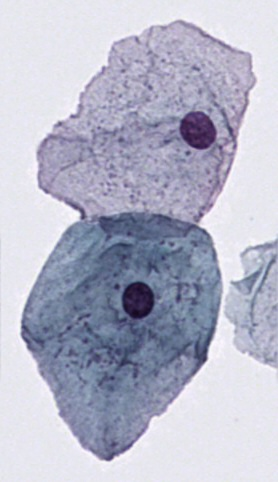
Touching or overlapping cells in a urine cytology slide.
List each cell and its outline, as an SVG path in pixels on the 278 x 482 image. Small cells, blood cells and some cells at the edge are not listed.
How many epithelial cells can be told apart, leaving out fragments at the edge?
Cells identified: 2 superficial squamous cells.
1. Superficial squamous epithelial cell: d="M188 21L155 25L141 34L114 42L109 49L107 63L84 88L72 116L58 122L37 147V184L40 189L74 208L85 221L96 223L116 239L168 241L192 229L209 213L217 201L235 158L237 134L247 110V93L255 84L253 60L248 52L209 36Z"
2. Superficial squamous epithelial cell: d="M197 225L157 213H115L102 215L97 219L80 220L67 228L44 263L25 303L21 317V335L37 362L39 372L53 391L60 415L80 444L104 461H111L126 452L147 431L152 418L172 404L181 389L207 361L223 300V281L213 238Z"